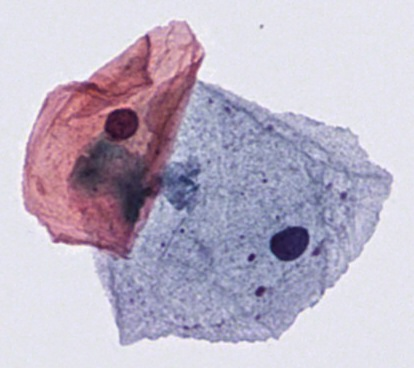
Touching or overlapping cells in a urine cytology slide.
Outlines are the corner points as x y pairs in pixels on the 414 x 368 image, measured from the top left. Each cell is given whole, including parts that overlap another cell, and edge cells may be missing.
Superficial squamous cell at [184 20 173 20 165 26 151 28 119 56 92 73 85 82 60 84 51 90 42 102 25 148 21 193 26 211 45 226 49 238 56 244 85 244 118 256 127 254 132 248 149 212 149 206 159 196 163 186 163 170 169 166 177 149 183 120 198 84 197 74 205 59 203 47 195 38 191 26]
Superficial squamous cell at [176 78 154 93 145 106 149 138 143 152 135 152 109 140 95 142 77 161 69 180 69 197 83 222 87 243 95 249 95 270 108 294 119 331 119 341 123 346 131 346 139 340 158 340 165 336 195 338 209 342 273 340 295 322 299 312 315 306 324 292 343 276 351 262 361 254 376 230 381 208 390 194 393 179 388 171 370 161 354 134 345 128 327 126 292 112 273 114 221 86 199 82 195 76]
Cells identified: 2 superficial squamous cells.